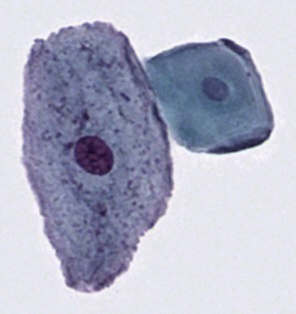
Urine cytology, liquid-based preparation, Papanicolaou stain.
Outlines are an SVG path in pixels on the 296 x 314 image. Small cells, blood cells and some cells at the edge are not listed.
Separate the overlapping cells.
In this view: 2 superficial squamous cells.
1. Superficial squamous epithelial cell: d="M230 39L182 44L152 57L144 65L146 79L157 96L171 137L182 147L196 153L223 155L256 147L270 137L274 127L272 107L262 87V77L254 65V59L248 50Z"
2. Superficial squamous epithelial cell: d="M106 21L66 27L56 31L50 38L38 39L24 67L22 92L23 166L44 217V233L62 265V275L70 288L84 293H97L111 286L127 271L141 237L167 211L168 200L174 189V168L166 121L129 39Z"